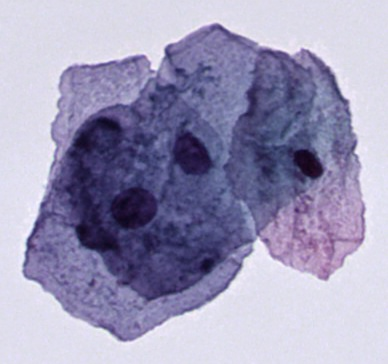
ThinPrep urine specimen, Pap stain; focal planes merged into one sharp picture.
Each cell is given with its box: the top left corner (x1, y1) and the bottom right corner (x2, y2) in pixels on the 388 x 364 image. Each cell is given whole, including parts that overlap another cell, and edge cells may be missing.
Superficial squamous cells: x1=124, y1=26, x2=316, y2=260; x1=51, y1=51, x2=186, y2=237; x1=226, y1=48, x2=366, y2=280; x1=22, y1=78, x2=257, y2=342
4 superficial squamous cells.